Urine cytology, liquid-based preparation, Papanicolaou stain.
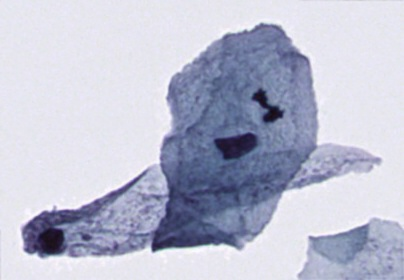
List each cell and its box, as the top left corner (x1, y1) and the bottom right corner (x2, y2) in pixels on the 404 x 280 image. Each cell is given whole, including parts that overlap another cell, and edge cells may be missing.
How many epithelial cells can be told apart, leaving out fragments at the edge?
2 superficial squamous cells.
- x1=151, y1=23, x2=318, y2=253: superficial squamous epithelial cell
- x1=22, y1=165, x2=194, y2=258: superficial squamous epithelial cell